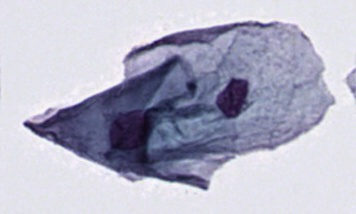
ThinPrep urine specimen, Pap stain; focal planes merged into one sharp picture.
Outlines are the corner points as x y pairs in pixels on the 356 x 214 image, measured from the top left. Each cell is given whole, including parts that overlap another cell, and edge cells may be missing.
- [324 60 317 54 314 43 295 24 276 20 267 24 248 20 177 31 152 42 137 43 124 57 126 72 123 81 107 101 107 120 119 126 123 132 120 139 109 148 105 158 107 161 123 159 140 164 167 160 227 162 247 151 272 152 289 145 314 129 324 114 335 105 335 99 324 81]: superficial squamous cell
- [237 157 237 127 228 114 213 103 219 87 218 72 195 76 189 60 178 55 172 55 165 62 69 107 47 108 22 124 27 130 75 157 132 183 155 179 166 183 190 184 208 192 214 173]: superficial squamous cell
Cells identified: 2 superficial squamous cells.